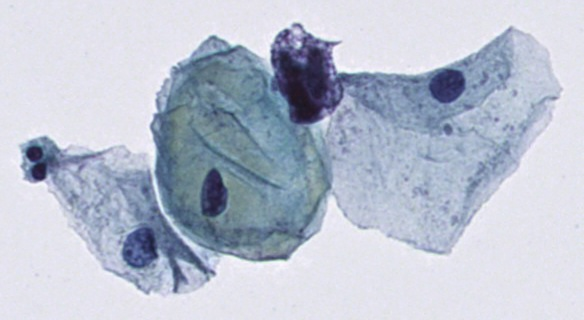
Touching or overlapping cells in a urine cytology slide.
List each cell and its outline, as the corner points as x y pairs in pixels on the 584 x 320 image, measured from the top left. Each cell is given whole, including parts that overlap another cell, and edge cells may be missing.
1. Superficial squamous cell: [545 48 524 31 508 28 472 56 432 72 414 76 342 74 337 77 334 85 336 98 330 110 324 139 324 158 332 196 342 214 358 228 375 228 388 237 402 240 416 249 432 254 450 254 469 221 498 186 516 170 524 152 550 122 552 110 562 89 553 75 550 56]
2. Superficial squamous cell: [215 34 206 39 193 54 173 66 170 76 159 89 156 98 157 111 151 120 157 152 155 184 175 229 194 244 217 254 243 260 285 260 301 244 318 235 322 228 328 196 334 182 330 151 325 136 317 124 292 118 290 105 266 62]
3. Superficial squamous cell: [59 153 50 172 48 186 59 200 70 227 82 236 104 270 123 278 145 294 167 296 190 294 216 276 220 260 216 252 211 248 196 247 188 243 172 228 161 212 152 182 149 159 124 146 112 146 100 152 82 146 72 146]
Cells identified: 3 superficial squamous cells.